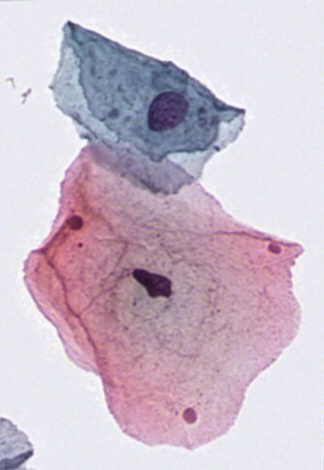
Papanicolaou-stained urine cytology from a healthy person.
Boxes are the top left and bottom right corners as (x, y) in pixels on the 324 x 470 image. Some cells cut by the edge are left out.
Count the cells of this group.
2 superficial squamous cells.
1. Superficial squamous epithelial cell: (50, 23), (246, 195)
2. Superficial squamous epithelial cell: (22, 139), (302, 449)